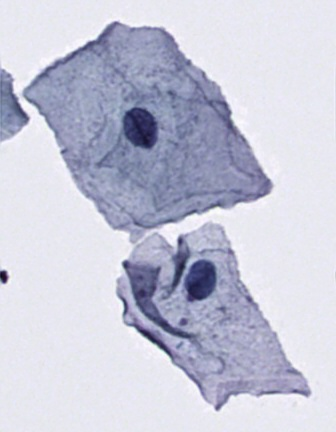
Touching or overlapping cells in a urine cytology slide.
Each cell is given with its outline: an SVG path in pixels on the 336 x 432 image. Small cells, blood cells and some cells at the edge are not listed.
- d="M24 90L28 102L39 109L50 124L70 176L82 194L96 204L114 229L153 230L162 224L180 222L191 214H202L208 210H228L234 205L254 202L262 196H268L274 188L254 158L250 145L235 126L230 106L221 90L181 53L171 33L163 28H130L122 22H112L97 39L51 63Z": superficial squamous epithelial cell
- d="M124 260V276L116 287L118 296L126 302L124 320L165 352L176 366L193 379L207 402L220 410L234 394L309 396L310 386L303 374L287 361L277 336L240 277L236 254L221 223L208 222L198 229L185 232L174 246L158 232L145 234Z": superficial squamous epithelial cell
Cells identified: 2 superficial squamous cells.